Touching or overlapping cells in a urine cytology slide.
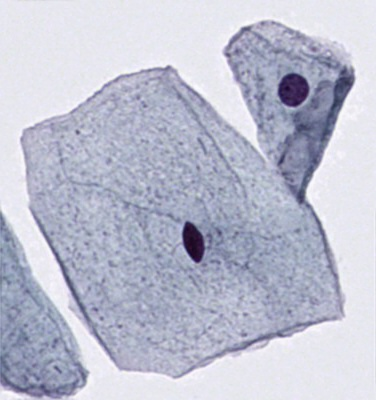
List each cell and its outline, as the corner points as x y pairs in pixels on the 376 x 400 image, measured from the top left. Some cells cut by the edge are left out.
Superficial squamous cell at [263 20 239 29 226 45 224 57 245 104 254 116 258 144 278 172 287 193 302 201 329 144 356 73 348 53 339 43 307 36 274 20]
Superficial squamous cell at [161 66 123 74 112 79 72 112 47 118 28 127 22 132 22 149 26 162 30 211 60 265 73 312 122 371 156 372 180 378 223 356 258 350 272 339 290 336 313 324 342 319 344 294 338 278 336 258 316 212 305 202 304 194 201 95 192 90 172 66]
2 superficial squamous cells.